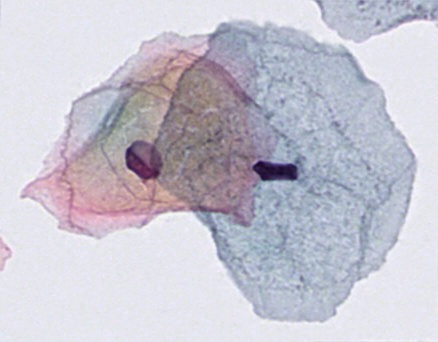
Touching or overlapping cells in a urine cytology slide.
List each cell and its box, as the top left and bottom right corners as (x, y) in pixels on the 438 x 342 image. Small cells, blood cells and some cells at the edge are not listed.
Superficial squamous cells: (21, 33), (295, 239); (155, 19), (417, 322)
Cells identified: 2 superficial squamous cells.